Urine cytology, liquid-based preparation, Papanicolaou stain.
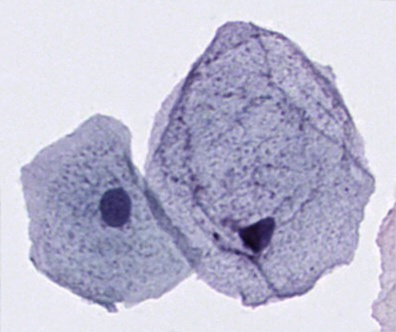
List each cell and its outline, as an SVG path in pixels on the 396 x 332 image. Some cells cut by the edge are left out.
1. Superficial squamous epithelial cell: d="M226 22L219 27L210 46L192 64L187 77L168 94L154 116L148 140V156L144 165V192L153 216L173 238L200 280L245 306H263L268 302L308 293L322 276L352 261L358 247V226L364 215V206L374 192L376 183L364 156L362 136L354 126V120L336 88V78L331 68L312 63L297 45L274 30L260 28L248 22Z"
2. Superficial squamous epithelial cell: d="M96 114L69 135L43 149L24 166L20 179L30 216V261L35 269L77 296L116 312L120 307L136 306L148 298L162 296L189 277L194 269L192 250L183 233L173 224L160 196L151 189L132 160V135L129 129L111 116Z"
2 superficial squamous cells.